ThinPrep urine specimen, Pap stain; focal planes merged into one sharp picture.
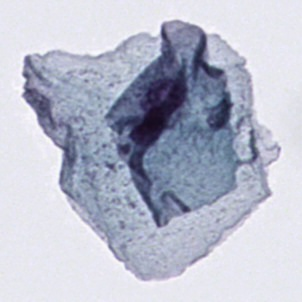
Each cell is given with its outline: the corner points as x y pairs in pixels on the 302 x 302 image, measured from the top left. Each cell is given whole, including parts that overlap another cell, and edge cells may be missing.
1. Superficial squamous cell: [183 21 165 22 159 38 150 33 136 34 122 42 117 49 90 57 50 51 45 55 28 55 23 63 23 99 37 114 45 133 63 149 59 186 70 201 73 211 109 245 118 260 143 281 166 281 179 276 190 264 204 258 238 230 250 214 271 197 267 168 281 153 270 131 260 126 255 119 253 81 245 59 222 38 208 35 193 24]
2. Superficial squamous cell: [188 19 167 19 161 24 158 55 145 72 111 104 106 120 128 157 137 187 151 208 154 221 162 226 184 212 196 211 216 203 229 192 235 191 235 179 243 163 234 145 235 122 229 79 222 68 210 63 204 30]
In this view: 2 superficial squamous cells.